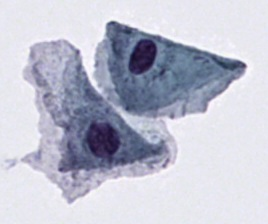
ThinPrep urine specimen, Pap stain; focal planes merged into one sharp picture.
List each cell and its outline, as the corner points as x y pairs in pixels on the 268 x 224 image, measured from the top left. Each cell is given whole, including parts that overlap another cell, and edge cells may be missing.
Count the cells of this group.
2 superficial squamous cells.
- [94 76 104 96 126 113 146 118 176 120 186 114 203 113 212 99 242 76 246 64 111 22 106 26 106 37 96 50]: superficial squamous cell
- [31 47 24 77 36 90 36 104 42 116 42 142 24 160 28 166 46 174 60 188 65 201 74 202 107 180 154 174 173 163 178 148 166 126 158 120 146 120 140 128 129 125 94 89 87 77 79 51 70 42 38 42]: superficial squamous cell